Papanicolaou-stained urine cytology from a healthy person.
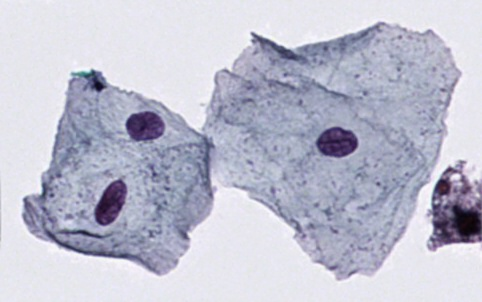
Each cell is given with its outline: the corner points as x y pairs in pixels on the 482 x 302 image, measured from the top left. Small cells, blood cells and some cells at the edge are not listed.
1. Superficial squamous cell: [435 31 409 31 392 23 381 22 344 37 304 45 297 49 288 49 264 37 253 36 236 62 229 69 219 69 215 74 215 87 207 107 207 118 201 135 203 160 214 183 247 191 251 198 289 223 299 246 308 258 328 268 339 280 343 281 352 275 372 275 377 272 392 248 405 235 417 207 419 192 433 173 441 145 447 136 447 110 461 74 451 49]
2. Superficial squamous cell: [77 73 70 78 67 86 65 110 57 127 53 159 41 180 43 190 39 195 29 195 23 199 21 217 38 239 86 255 129 259 151 273 165 275 175 269 180 258 186 254 191 246 190 232 206 218 213 207 211 144 204 135 158 101 132 91 118 89 97 71]
Cells identified: 2 superficial squamous cells.